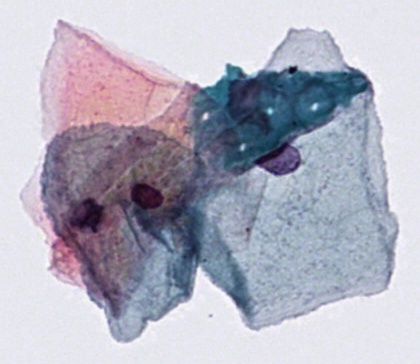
Urine cytology, liquid-based preparation, Papanicolaou stain.
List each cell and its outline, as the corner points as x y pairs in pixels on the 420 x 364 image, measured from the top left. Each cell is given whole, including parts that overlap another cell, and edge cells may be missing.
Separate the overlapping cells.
In this view: 3 superficial squamous cells.
Superficial squamous cell at [60 17 50 31 45 66 39 84 40 120 47 135 47 145 41 164 29 181 20 202 41 235 46 249 49 274 74 284 92 298 123 312 134 283 173 218 203 175 223 153 232 132 231 112 228 105 210 89 100 30]
Superficial squamous cell at [310 25 288 27 255 73 204 122 172 219 176 245 185 263 199 277 235 299 245 311 249 324 257 329 269 329 288 321 297 313 311 311 324 304 379 293 390 284 391 291 403 240 402 225 389 199 380 118 370 81 357 64 345 60 329 32]
Superficial squamous cell at [94 119 85 124 64 128 50 140 42 159 39 197 52 229 79 258 84 286 92 299 102 306 110 332 118 342 128 342 141 333 147 319 177 308 193 292 195 299 206 248 210 206 209 170 204 156 197 148 166 136 156 127 135 120 108 122]